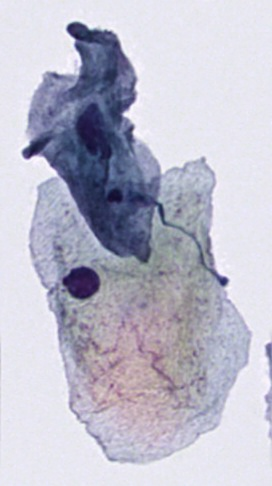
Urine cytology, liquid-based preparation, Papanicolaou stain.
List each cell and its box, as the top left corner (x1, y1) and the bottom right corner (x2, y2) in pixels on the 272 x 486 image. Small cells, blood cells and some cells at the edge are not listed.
1. Superficial squamous epithelial cell: x1=22, y1=25, x2=160, y2=257
2. Superficial squamous epithelial cell: x1=28, y1=159, x2=252, y2=463
In this view: 2 superficial squamous cells.